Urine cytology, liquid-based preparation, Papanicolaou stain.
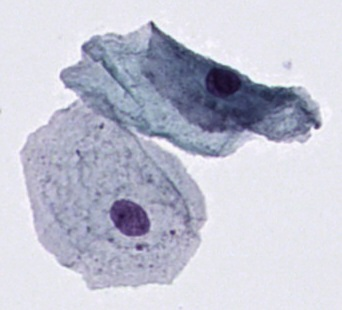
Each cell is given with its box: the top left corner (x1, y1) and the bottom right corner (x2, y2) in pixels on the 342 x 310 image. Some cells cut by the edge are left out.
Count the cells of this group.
Cells identified: 2 superficial squamous cells.
Superficial squamous epithelial cell at x1=60, y1=21, x2=321, y2=157
Superficial squamous epithelial cell at x1=20, y1=91, x2=208, y2=290